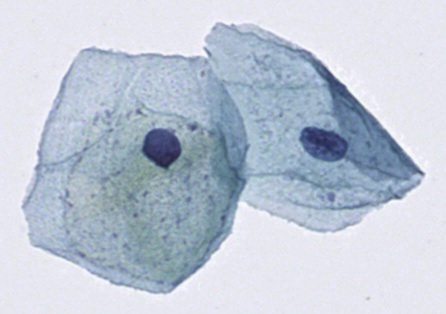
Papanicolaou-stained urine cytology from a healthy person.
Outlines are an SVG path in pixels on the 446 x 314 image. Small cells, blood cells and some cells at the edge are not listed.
Superficial squamous cell at d="M208 33L203 42L209 61L205 99L209 124L217 145L215 175L221 184L245 203L276 217L293 221L305 229L334 233L355 226L377 207L401 199L425 179V173L383 125L334 78L316 56L299 45L251 23H218Z"
Superficial squamous cell at d="M90 47L75 57L61 83L41 133L37 166L23 201V212L29 225V241L42 250L81 265L114 285L155 295H167L192 276L233 231L238 203L247 182L249 140L245 124L226 85L208 59L157 53L131 55Z"
Cells identified: 2 superficial squamous cells.